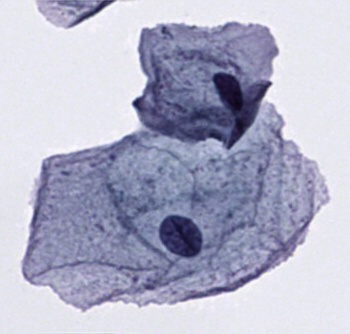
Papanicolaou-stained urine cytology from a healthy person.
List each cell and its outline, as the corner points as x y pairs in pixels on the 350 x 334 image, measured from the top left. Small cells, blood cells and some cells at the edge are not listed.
Superficial squamous cell at [271 31 258 23 245 25 236 21 217 27 164 23 143 30 139 37 139 59 143 73 147 76 147 85 142 96 133 105 141 124 159 135 173 137 185 143 213 139 231 147 255 121 261 101 273 79 273 62 279 48]
Superficial squamous cell at [329 190 318 166 303 156 295 143 281 137 283 121 275 107 263 103 239 113 232 113 221 107 208 107 170 119 159 127 143 127 115 143 46 158 41 165 31 195 33 219 21 271 29 283 51 287 67 305 78 309 91 309 111 301 123 301 141 307 175 305 189 299 233 291 290 258 306 239 309 223 316 212 328 204]
Cells identified: 2 superficial squamous cells.